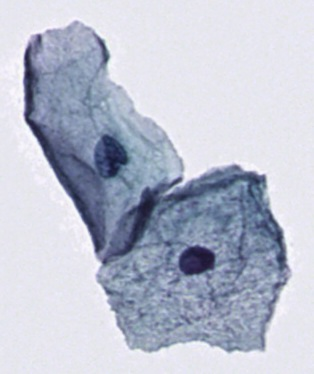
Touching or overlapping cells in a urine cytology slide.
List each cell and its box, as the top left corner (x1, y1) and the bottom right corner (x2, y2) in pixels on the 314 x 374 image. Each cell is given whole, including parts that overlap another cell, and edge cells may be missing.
Superficial squamous cells: x1=23, y1=21, x2=185, y2=261; x1=95, y1=165, x2=291, y2=353
In this view: 2 superficial squamous cells.